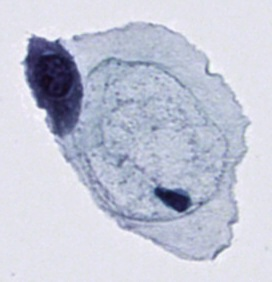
Papanicolaou-stained urine cytology from a healthy person.
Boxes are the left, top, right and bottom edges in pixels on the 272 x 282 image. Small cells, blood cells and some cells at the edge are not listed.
1. Superficial squamous cell: left=22, top=37, right=82, bottom=137
2. Superficial squamous cell: left=48, top=21, right=250, bottom=261
2 superficial squamous cells.